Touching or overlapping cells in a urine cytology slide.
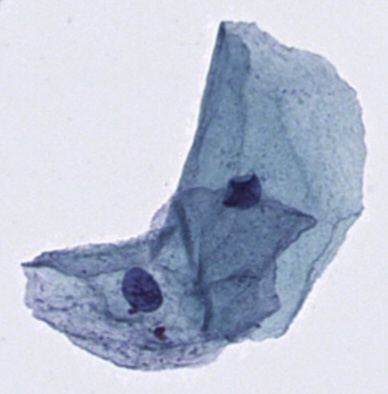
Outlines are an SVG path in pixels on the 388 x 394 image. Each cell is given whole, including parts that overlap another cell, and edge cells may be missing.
Superficial squamous cell at d="M225 21L218 29L200 104L198 129L184 163L180 185L175 195L155 217L150 232L156 248L158 270L164 279L183 293L188 311L210 334L226 343H239L244 339L261 341L280 337L288 331L312 285L335 257L353 222L360 217L362 169L366 159L362 111L356 92L339 78L330 62L316 53L282 45L256 24L248 21Z"
Superficial squamous cell at d="M298 220L290 209L250 187L226 191L196 189L179 193L157 212L151 229L145 235L116 243H89L71 249L46 251L24 263L22 271L28 280L25 302L37 320L61 331L84 351L119 367L137 371L204 367L214 361L229 343L245 340L274 306L278 258L282 249L294 237Z"
Cells identified: 2 superficial squamous cells.